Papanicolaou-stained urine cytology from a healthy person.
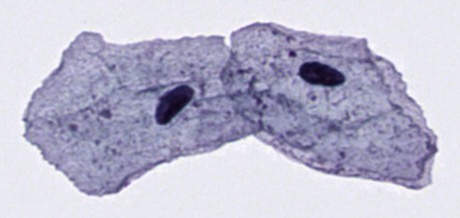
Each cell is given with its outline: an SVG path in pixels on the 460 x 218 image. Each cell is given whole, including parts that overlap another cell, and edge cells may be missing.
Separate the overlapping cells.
2 superficial squamous cells.
Superficial squamous epithelial cell at d="M230 35V53L222 72V83L232 109L248 133L282 156L315 171L339 177L382 181L413 191L429 185L438 139L427 125L417 102L407 94L398 69L388 59L371 52L365 40L338 35H315L286 29L275 23H252Z"
Superficial squamous epithelial cell at d="M24 112L26 141L35 145L45 160L62 171L79 190L87 195L103 197L122 191L134 179L158 164L186 155L213 151L246 135H253L258 130L262 118V99L252 85L249 69L230 51L226 39L222 36L196 35L114 45L106 43L95 31H84L64 51L59 65L36 89Z"